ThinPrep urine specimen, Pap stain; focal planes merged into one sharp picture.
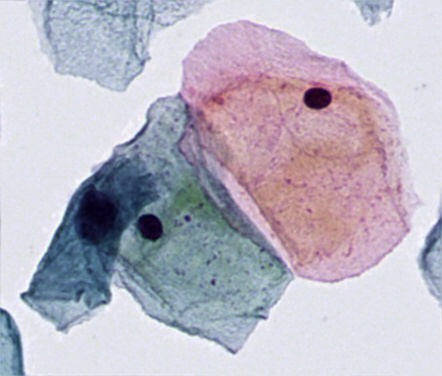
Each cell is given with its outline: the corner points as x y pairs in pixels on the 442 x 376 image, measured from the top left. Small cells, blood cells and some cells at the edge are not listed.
Superficial squamous cell at [213 28 196 43 183 62 179 100 183 106 185 129 177 145 181 158 191 166 206 191 229 214 247 215 250 212 254 214 269 232 275 247 295 276 314 282 342 282 379 264 409 234 411 216 421 206 421 200 413 189 407 151 399 132 399 116 389 96 359 77 343 61 317 54 301 40 281 30 247 20]
Superficial squamous cell at [164 96 150 105 141 131 131 141 115 148 110 162 100 173 107 207 110 277 115 286 128 291 141 304 143 311 155 320 186 334 211 340 227 351 236 353 293 280 293 272 255 222 233 200 223 184 222 175 231 161 231 148 228 142 205 120 200 110 188 103 181 94]
Superficial squamous cell at [130 142 115 147 110 159 101 164 95 174 76 190 51 240 51 246 38 264 28 288 21 295 29 308 45 317 60 332 71 330 109 304 111 271 119 253 123 233 138 213 153 200 153 178]
In this view: 3 superficial squamous cells.